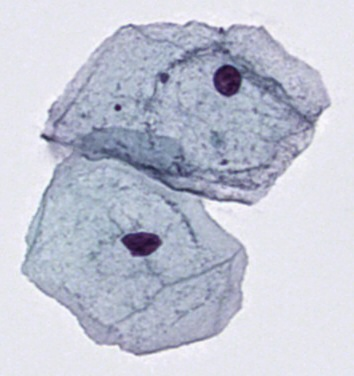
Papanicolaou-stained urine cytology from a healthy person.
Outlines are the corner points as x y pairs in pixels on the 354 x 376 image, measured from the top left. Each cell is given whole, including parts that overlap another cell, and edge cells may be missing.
1. Superficial squamous epithelial cell: [49 109 41 138 49 144 52 155 61 162 94 162 111 158 126 162 139 172 179 192 194 194 207 200 255 204 269 192 274 181 311 144 317 119 331 105 331 98 318 73 288 53 263 26 235 24 229 28 217 28 205 22 191 20 183 24 129 24 119 29 94 51 68 84 61 98]
2. Superficial squamous epithelial cell: [87 132 58 164 44 192 39 210 28 226 25 235 27 254 21 267 23 275 41 292 73 312 90 338 103 346 119 346 130 354 146 356 217 336 225 330 243 304 241 284 247 266 247 254 243 244 212 219 203 198 192 190 183 153 173 139 135 128 98 128]
Cells identified: 2 superficial squamous cells.